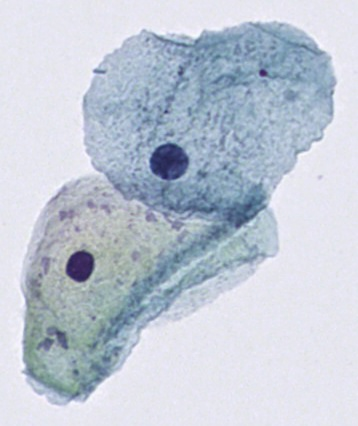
Touching or overlapping cells in a urine cytology slide.
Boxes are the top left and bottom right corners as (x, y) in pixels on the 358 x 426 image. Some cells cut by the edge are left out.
Superficial squamous epithelial cell at (83, 21), (337, 229)
Superficial squamous epithelial cell at (21, 169), (277, 405)
Cells identified: 2 superficial squamous cells.